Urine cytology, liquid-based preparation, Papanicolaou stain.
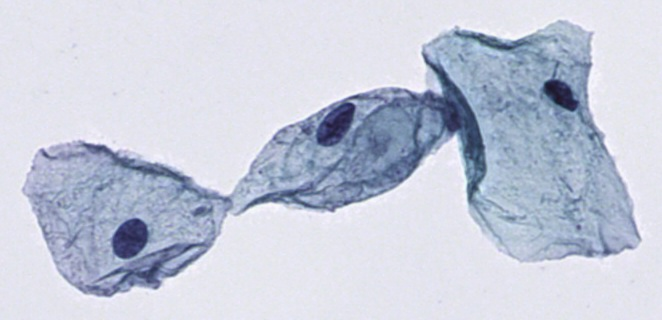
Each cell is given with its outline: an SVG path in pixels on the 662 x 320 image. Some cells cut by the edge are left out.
Superficial squamous epithelial cell at d="M564 20H557L543 30L515 40L453 28L426 43L421 51L432 86L439 95L444 123L457 134L467 177L469 213L496 247L523 262L560 260L569 256L602 258L632 250L641 242L633 219V202L605 146L603 132L595 126L589 108L587 78L591 72V36L575 24Z"
Superficial squamous epithelial cell at d="M467 108L439 92L416 94L401 88H379L343 99L312 114L307 120L278 131L267 142L235 187L229 199V210L234 214H241L257 204L276 202L289 208L327 212L387 192L404 181L426 155L445 144L453 134H459L470 120Z"
Superficial squamous epithelial cell at d="M37 150L23 185V192L34 208L43 237L60 274L67 282L89 296L110 298L134 288L159 290L168 278L198 261L221 233L229 212V200L215 190L199 185L176 168L145 161L129 150H112L105 145L83 140L63 142Z"
Cells identified: 3 superficial squamous cells.